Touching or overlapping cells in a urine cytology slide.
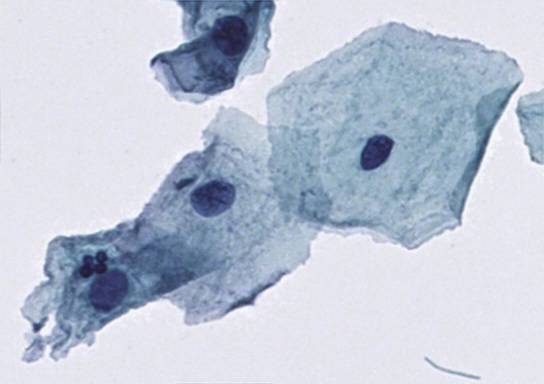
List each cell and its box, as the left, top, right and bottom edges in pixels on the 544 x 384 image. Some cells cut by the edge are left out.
Superficial squamous cells: left=266, top=22, right=522, bottom=250; left=122, top=106, right=330, bottom=326; left=22, top=216, right=215, bottom=361
In this view: 3 superficial squamous cells.